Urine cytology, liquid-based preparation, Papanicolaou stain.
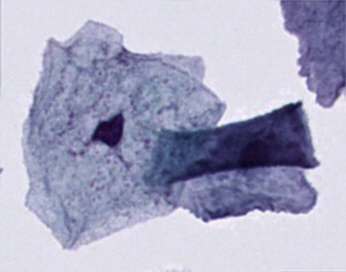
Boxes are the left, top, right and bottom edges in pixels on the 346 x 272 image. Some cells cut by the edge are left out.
Superficial squamous cells: left=21, top=20, right=225, bottom=250; left=145, top=102, right=319, bottom=222
In this view: 2 superficial squamous cells.